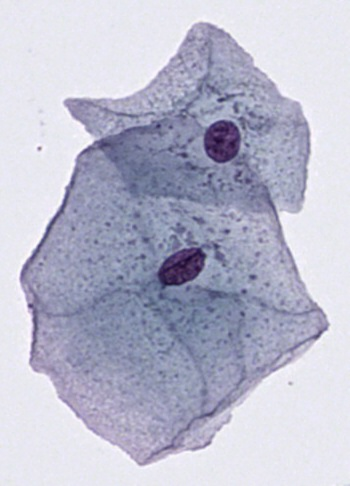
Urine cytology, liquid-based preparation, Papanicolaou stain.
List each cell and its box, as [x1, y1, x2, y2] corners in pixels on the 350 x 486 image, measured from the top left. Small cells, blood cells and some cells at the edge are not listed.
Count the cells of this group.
2 superficial squamous cells.
1. Superficial squamous cell: [65, 22, 311, 213]
2. Superficial squamous cell: [19, 111, 329, 465]